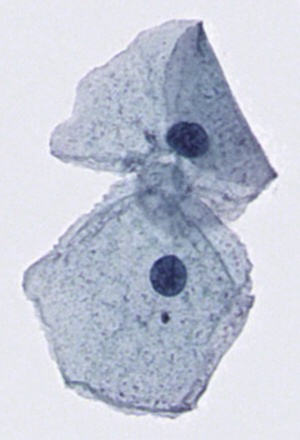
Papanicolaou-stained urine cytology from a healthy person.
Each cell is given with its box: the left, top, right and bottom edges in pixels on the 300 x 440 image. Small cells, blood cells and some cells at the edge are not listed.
- left=50, top=20, right=278, bottom=232: superficial squamous cell
- left=22, top=160, right=254, bottom=418: superficial squamous cell
Cells identified: 2 superficial squamous cells.